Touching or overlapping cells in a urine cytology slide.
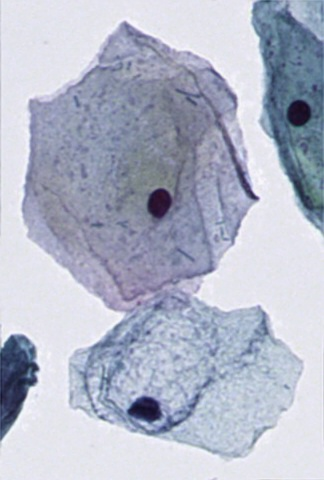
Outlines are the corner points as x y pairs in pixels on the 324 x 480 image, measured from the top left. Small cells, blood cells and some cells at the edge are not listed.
1. Superficial squamous epithelial cell: [124 22 102 44 94 66 83 77 69 83 54 96 41 96 29 102 30 157 22 215 29 238 64 266 82 286 115 311 133 314 157 305 170 291 175 291 184 298 194 295 198 290 200 277 217 268 225 252 235 242 246 212 256 202 256 192 252 187 244 134 238 121 238 99 225 79 201 56 174 51 152 36 146 36 130 22]
2. Superficial squamous epithelial cell: [70 357 68 403 73 409 127 431 196 446 226 460 247 457 259 437 275 426 278 418 294 401 296 386 304 370 300 358 276 338 271 320 264 309 252 306 238 310 220 310 206 304 177 284 162 289 149 303 116 324 94 346 80 348]
In this view: 2 superficial squamous cells.